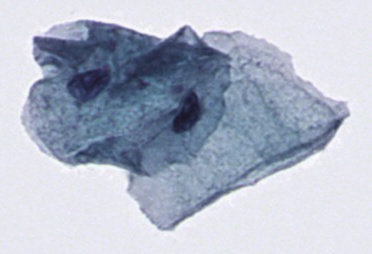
ThinPrep urine specimen, Pap stain; focal planes merged into one sharp picture.
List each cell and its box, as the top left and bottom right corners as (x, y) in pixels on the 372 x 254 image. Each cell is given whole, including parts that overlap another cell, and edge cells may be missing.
- (22, 21), (228, 173): superficial squamous epithelial cell
- (116, 31), (350, 231): superficial squamous epithelial cell
In this view: 2 superficial squamous cells.